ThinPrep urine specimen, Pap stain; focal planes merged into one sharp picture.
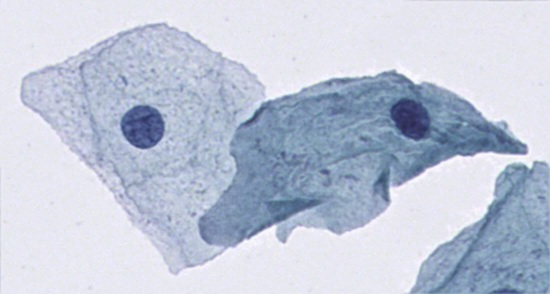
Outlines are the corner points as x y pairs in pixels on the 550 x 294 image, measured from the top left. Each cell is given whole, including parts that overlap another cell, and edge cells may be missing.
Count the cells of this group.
Cells identified: 2 superficial squamous cells.
Superficial squamous cell at [155 23 123 31 75 57 31 72 21 83 21 100 41 115 55 129 63 143 112 190 135 227 153 242 170 271 180 273 189 267 208 262 221 249 240 243 248 235 250 220 265 204 263 189 273 160 271 119 265 109 265 89 245 65 217 54 183 31 167 24]
Superficial squamous cell at [527 147 511 135 508 126 487 120 463 98 433 83 413 84 405 75 395 71 387 71 375 77 329 79 311 85 299 93 277 97 261 104 249 119 235 129 229 144 235 161 233 181 202 214 199 233 203 239 219 247 232 247 276 223 279 225 278 232 285 227 313 227 343 233 365 225 386 208 391 186 415 178 454 155 475 155 486 151 520 157 527 154]